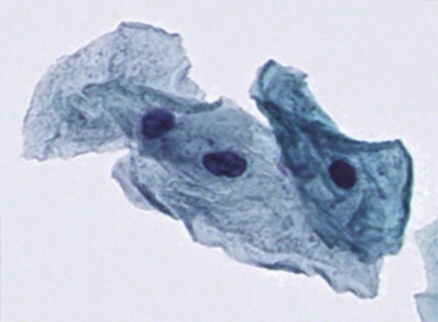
Touching or overlapping cells in a urine cytology slide.
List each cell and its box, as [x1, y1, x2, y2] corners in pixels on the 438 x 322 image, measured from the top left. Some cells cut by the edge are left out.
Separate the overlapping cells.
3 superficial squamous cells.
1. Superficial squamous epithelial cell: [23, 21, 213, 173]
2. Superficial squamous epithelial cell: [249, 61, 413, 260]
3. Superficial squamous epithelial cell: [85, 82, 383, 299]